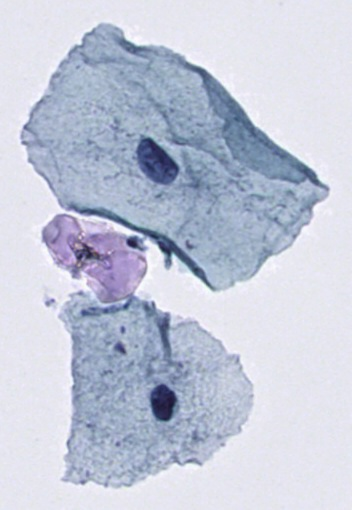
ThinPrep urine specimen, Pap stain; focal planes merged into one sharp picture.
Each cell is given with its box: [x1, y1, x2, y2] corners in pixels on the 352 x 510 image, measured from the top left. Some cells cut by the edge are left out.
1. Superficial squamous epithelial cell: [21, 23, 330, 291]
2. Superficial squamous epithelial cell: [60, 291, 254, 489]
Cells identified: 2 superficial squamous cells.